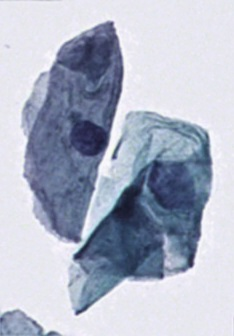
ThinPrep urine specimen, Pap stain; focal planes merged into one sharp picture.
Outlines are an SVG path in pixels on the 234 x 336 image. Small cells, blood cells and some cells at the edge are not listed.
1. Superficial squamous cell: d="M112 22L97 25L65 42L57 53L52 68L37 80L23 106V128L27 136L23 174L33 193V214L47 231L65 242H77L83 232V222L94 190L97 170L107 150L109 132L123 86V57L117 30Z"
2. Superficial squamous cell: d="M139 110L124 116L121 132L109 154V170L127 187L121 200L124 207L149 217L163 234V273L176 276L192 269L201 236V216L211 196L213 183L211 142L207 132L200 126Z"
3. Superficial squamous cell: d="M134 188L122 193L115 210L100 222L71 261L67 289L73 312L83 314L109 290L125 280L150 282L162 279L165 275L163 234L141 202L139 192Z"
In this view: 3 superficial squamous cells.